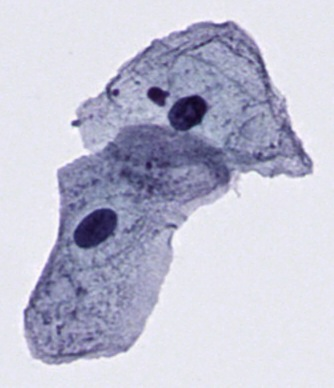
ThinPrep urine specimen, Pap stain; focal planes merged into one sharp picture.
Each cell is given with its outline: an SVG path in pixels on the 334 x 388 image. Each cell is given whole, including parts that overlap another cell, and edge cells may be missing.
1. Superficial squamous epithelial cell: d="M75 112V121L85 148L99 158L115 164L141 188L157 196L181 195V180L191 172L227 182L235 172H257L268 178L282 174L299 178L313 172V162L291 125L285 99L274 87L254 39L237 22H195L184 30L153 40L147 48L123 64L99 96H93L82 103Z"
2. Superficial squamous epithelial cell: d="M213 144L201 136L182 134L163 125L141 124L121 133L103 150L82 156L58 170L59 234L33 288L23 317V330L33 358L58 366L76 360L119 355L135 344L156 306L163 280L168 273L173 256L171 241L175 230L195 209L220 197L232 180L230 168Z"
Cells identified: 2 superficial squamous cells.